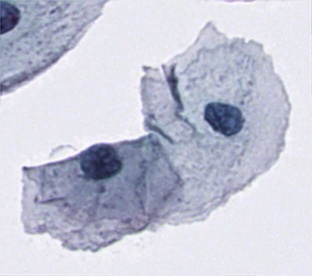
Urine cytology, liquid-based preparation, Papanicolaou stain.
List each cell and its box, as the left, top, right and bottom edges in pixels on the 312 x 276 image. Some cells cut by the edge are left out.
Superficial squamous cell at left=140, top=22, right=290, bottom=224
Superficial squamous cell at left=22, top=134, right=182, bottom=252
2 superficial squamous cells.